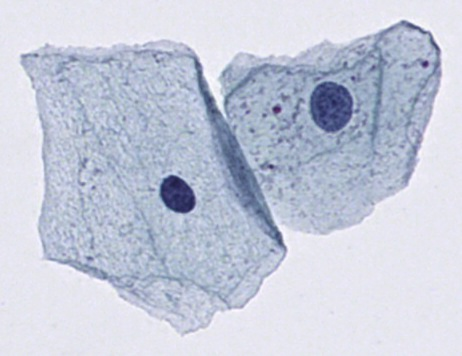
Touching or overlapping cells in a urine cytology slide.
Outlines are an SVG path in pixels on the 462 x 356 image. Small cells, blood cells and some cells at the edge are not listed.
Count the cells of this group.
2 superficial squamous cells.
1. Superficial squamous epithelial cell: d="M432 35L409 22H398L387 30L343 46L321 42L297 56L261 58L242 52L234 57L219 78L223 89L225 118L217 124V141L221 156L229 168L243 204L254 212L260 209L267 210L283 228L311 234H330L355 225L368 216L377 202L405 188L417 166L419 148L433 112L435 94L441 83V51Z"
2. Superficial squamous epithelial cell: d="M22 56L21 65L29 74L35 88L37 112L43 129L41 154L45 173V196L39 218V234L44 257L72 266L94 278L111 282L123 300L166 321L183 334H192L208 327L217 310H235L246 305L257 294L263 279L281 264L287 255V248L236 136L217 109L199 56L188 45L175 40H154L137 46L117 44L108 48L42 46Z"